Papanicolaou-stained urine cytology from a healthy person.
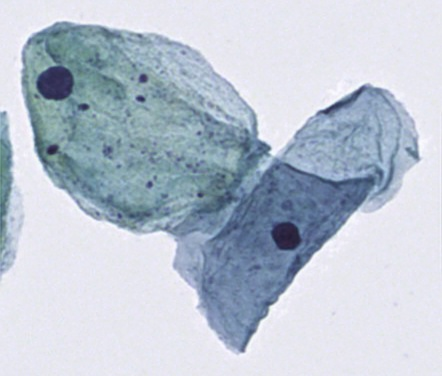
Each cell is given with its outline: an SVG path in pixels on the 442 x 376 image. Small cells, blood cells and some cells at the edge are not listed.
Superficial squamous cell at d="M25 42L21 88L33 126L35 150L54 184L71 194L82 211L91 218L115 224L135 234L169 232L179 238L196 227L217 228L223 225L233 210L256 188L271 158V148L267 142L257 138L259 124L255 112L198 51L159 34H137L102 26H81L71 22H55Z"
Superficial squamous cell at d="M370 84L347 94L333 106L308 119L279 156L283 163L310 179L317 191L349 212H377L394 197L404 174L421 157L417 128L406 110L390 92Z"
Superficial squamous cell at d="M360 183L334 182L317 177L277 158L268 161L262 168L249 194L237 202L221 227L216 230L209 228L215 213L210 204H202L189 214L175 235L177 250L173 266L199 294L200 312L231 352H245L258 326L299 270L343 226L347 218L361 208L365 190Z"
In this view: 3 superficial squamous cells.